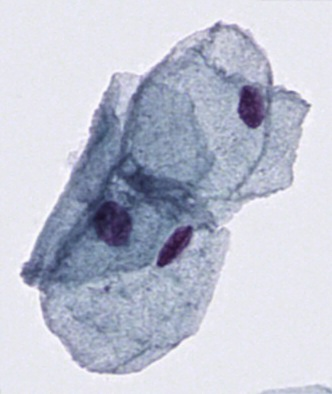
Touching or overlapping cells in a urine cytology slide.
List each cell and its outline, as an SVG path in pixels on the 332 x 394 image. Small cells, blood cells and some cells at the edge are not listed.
Superficial squamous cell at d="M224 22L214 23L176 44L142 78L126 112V152L118 166L119 177L138 194L160 203L178 215L206 225H224L238 213L239 208L253 199L268 197L291 185L294 180V163L302 137V126L310 110L309 102L299 94L272 83V71L266 53L251 33L240 26Z"
Superficial squamous cell at d="M187 98L172 89L148 85L134 73L122 71L113 76L96 107L88 145L76 162L68 185L54 211L50 213L30 259L21 267L20 275L23 282L45 291L54 287H77L116 275L141 271L156 261L170 231L192 217L206 216L192 184L207 169L210 154L192 104Z"
Superficial squamous cell at d="M129 156H123L114 171L110 187L68 235L38 284L42 317L48 328L59 336L79 366L103 375H131L144 369L197 331L212 301L230 245L229 231L212 220L200 199L183 182L144 169Z"
In this view: 3 superficial squamous cells.